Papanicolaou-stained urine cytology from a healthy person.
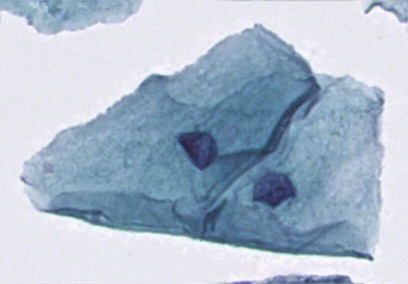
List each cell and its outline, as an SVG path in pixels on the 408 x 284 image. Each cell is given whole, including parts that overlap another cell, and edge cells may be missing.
Superficial squamous cell at d="M322 80L312 74L307 61L293 47L268 28L254 26L224 39L201 59L176 75L147 77L136 92L127 95L88 124L62 130L45 149L27 161L20 172V178L28 189L31 203L44 212L126 232L175 234L210 240V227L215 210L240 180L281 151L288 143L295 125L317 109L324 95Z"
Superficial squamous cell at d="M382 90L365 86L351 76H317L279 107L269 105L264 95L254 90L241 94L212 111L198 128L190 130L184 136V145L194 154L196 167L190 176L187 192L174 204L182 233L207 242L294 256L372 260L380 233L382 206Z"
2 superficial squamous cells.